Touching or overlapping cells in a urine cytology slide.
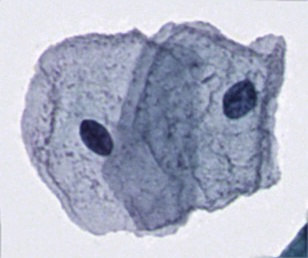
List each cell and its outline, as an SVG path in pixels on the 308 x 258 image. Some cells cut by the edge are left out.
- d="M48 47L36 63L20 123L23 143L40 179L56 193L68 217L94 235L128 229L139 235L163 237L179 230L194 209L198 129L204 110L202 99L194 88L181 56L168 46L148 38L138 29H131L126 33H84Z": superficial squamous epithelial cell
- d="M280 35H264L250 45H241L224 36L214 25L204 21L168 23L160 27L136 68L127 93L122 121L116 129L114 147L104 165L105 180L122 205L130 211L138 230H143L153 210L168 201H174L188 211H216L239 197L268 189L280 180L282 174L278 165V142L274 133L278 95L284 82L286 43Z": superficial squamous epithelial cell
2 superficial squamous cells.